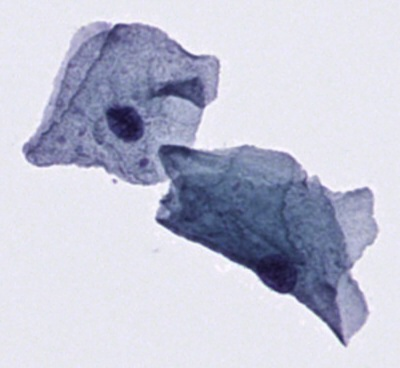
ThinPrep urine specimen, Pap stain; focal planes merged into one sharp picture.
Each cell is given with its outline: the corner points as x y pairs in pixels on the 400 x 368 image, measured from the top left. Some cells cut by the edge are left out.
1. Superficial squamous epithelial cell: [88 23 72 38 67 56 54 80 42 124 22 149 24 157 35 166 100 166 116 178 138 186 151 186 171 178 174 155 194 144 202 111 216 99 220 73 217 58 189 54 154 26]
2. Superficial squamous epithelial cell: [164 146 160 152 160 162 170 184 154 212 156 221 182 238 206 246 235 263 248 267 274 292 293 294 299 302 318 314 337 339 348 346 368 320 368 304 350 274 350 268 378 236 378 225 374 220 374 194 371 189 359 188 335 194 326 189 318 178 305 171 291 155 280 150 264 150 246 144 218 150 196 150 173 144]
In this view: 2 superficial squamous cells.